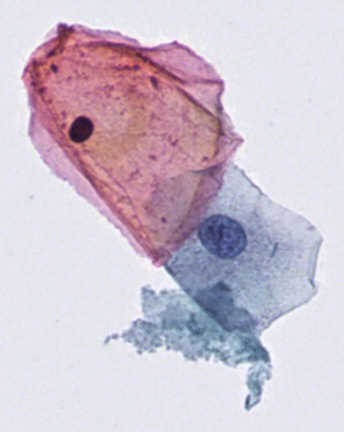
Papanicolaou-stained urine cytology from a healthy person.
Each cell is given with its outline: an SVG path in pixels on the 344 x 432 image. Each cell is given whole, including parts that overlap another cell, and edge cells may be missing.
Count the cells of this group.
In this view: 2 superficial squamous cells.
1. Superficial squamous epithelial cell: d="M56 24L45 41L31 54L22 70V81L30 106L28 136L54 175L86 198L113 227L122 232L136 252L148 256L155 265L164 266L170 256L192 238L222 188L224 170L242 144V137L235 130L222 104L224 84L212 66L182 42H169L147 48L132 37L112 30H94L79 24Z"
2. Superficial squamous epithelial cell: d="M166 180L153 192L144 212L148 256L156 266H166L168 274L206 312L232 331L257 334L271 325L278 316L294 310L315 296L318 285L314 273L318 252L322 246V235L308 220L267 199L242 169L230 162L208 166L203 170L180 174Z"